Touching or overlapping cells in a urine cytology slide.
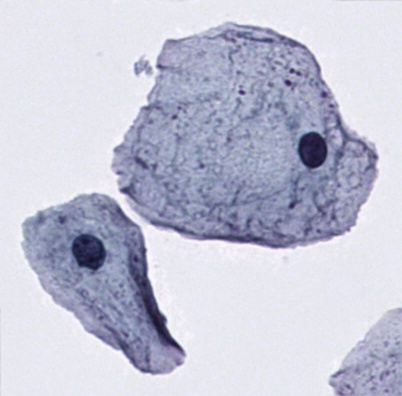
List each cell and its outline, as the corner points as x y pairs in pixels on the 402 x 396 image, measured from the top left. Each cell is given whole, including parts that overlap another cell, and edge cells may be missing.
- [167 41 156 59 157 79 148 102 139 110 135 122 111 159 111 168 119 179 119 190 140 218 153 226 175 230 185 238 193 240 225 240 268 248 294 248 326 242 351 230 359 208 369 198 377 182 377 148 368 139 344 125 334 94 322 78 319 65 310 50 273 29 243 26 233 22 219 24 188 38]: superficial squamous epithelial cell
- [29 216 21 227 23 252 44 290 59 306 73 312 87 332 121 350 132 365 146 374 162 376 182 365 187 357 186 350 172 336 167 320 156 304 153 284 147 270 147 247 142 229 119 204 104 194 81 194 63 204]: superficial squamous epithelial cell
Cells identified: 2 superficial squamous cells.